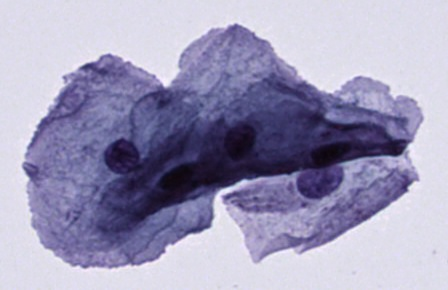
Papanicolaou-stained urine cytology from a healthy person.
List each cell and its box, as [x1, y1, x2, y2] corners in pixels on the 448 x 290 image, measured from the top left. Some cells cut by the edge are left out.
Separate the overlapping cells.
Cells identified: 2 superficial squamous cells.
Superficial squamous cells: [222, 77, 425, 262]; [22, 54, 241, 268]